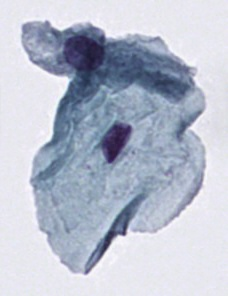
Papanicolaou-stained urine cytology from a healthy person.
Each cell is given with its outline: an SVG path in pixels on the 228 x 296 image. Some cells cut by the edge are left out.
1. Superficial squamous epithelial cell: d="M22 26L20 36L26 54L32 62L46 71L70 76L75 80L101 82L110 86H122L129 82L128 76L120 75L113 68L108 39L97 26L84 22L58 31L46 20L30 21Z"
2. Superficial squamous epithelial cell: d="M162 38L130 34L106 40L99 58L93 65L79 71L69 84L68 92L58 106L53 138L34 157L30 185L34 190L36 220L62 264L76 274H88L116 237L126 232H158L170 224L193 201L202 187L206 170V150L201 140L191 131V125L205 109L206 100L194 84L195 72L171 53Z"
Cells identified: 2 superficial squamous cells.